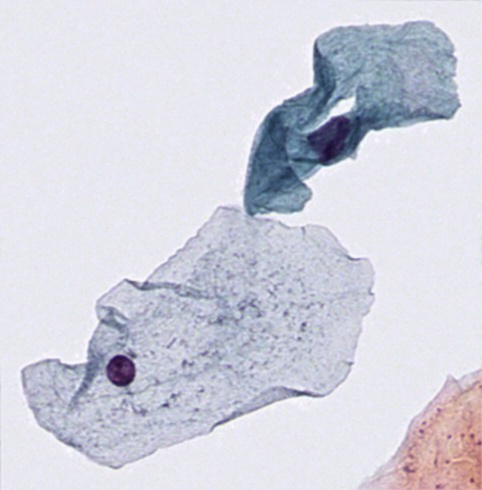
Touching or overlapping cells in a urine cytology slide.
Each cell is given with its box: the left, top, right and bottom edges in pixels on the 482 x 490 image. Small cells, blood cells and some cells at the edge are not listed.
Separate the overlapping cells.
Cells identified: 2 superficial squamous cells.
Superficial squamous cells: left=241, top=23, right=461, bottom=218; left=22, top=208, right=371, bottom=472